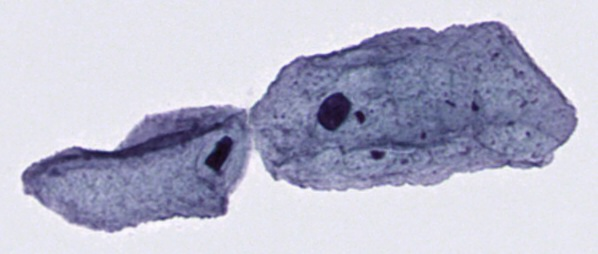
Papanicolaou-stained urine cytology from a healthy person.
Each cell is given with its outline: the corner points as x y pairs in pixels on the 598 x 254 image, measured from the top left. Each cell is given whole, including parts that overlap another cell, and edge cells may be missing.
Superficial squamous epithelial cell at [577 111 555 83 537 67 509 28 498 21 486 21 474 25 452 25 439 33 429 27 395 29 369 37 346 49 298 57 281 69 265 95 252 107 248 119 252 141 273 178 311 189 370 189 381 185 439 185 455 173 472 173 499 167 543 167 551 162 555 149 567 141 576 129]
Superficial squamous epithelial cell at [251 121 243 109 233 105 187 107 157 113 142 120 118 150 107 153 87 149 65 149 31 165 24 173 21 185 27 194 75 225 108 233 116 233 125 227 135 227 148 221 174 217 221 217 228 211 229 195 237 189 247 173 253 152]
Cells identified: 2 superficial squamous cells.